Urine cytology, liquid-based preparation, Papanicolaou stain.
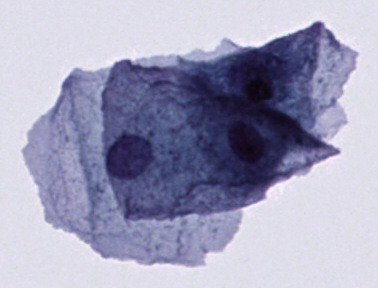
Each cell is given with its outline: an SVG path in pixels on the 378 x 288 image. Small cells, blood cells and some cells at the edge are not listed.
1. Superficial squamous cell: d="M319 22L302 26L276 41L243 46L224 58L180 55L178 85L195 146L210 165L212 175L237 197L268 186L276 179L282 161L308 135L318 116L340 98L347 75L354 69L356 53L346 50L342 43L336 41L332 32Z"
2. Superficial squamous cell: d="M105 82L100 105L102 163L115 207L128 220H170L190 214L223 213L258 204L267 198V190L292 176H304L312 164L342 152L310 134L293 118L260 100L220 91L198 73H187L173 67H147L128 59H119L113 64Z"
3. Superficial squamous cell: d="M348 114L339 102L319 87L309 71L273 55L239 47L228 39L208 54L195 51L181 56L143 58L104 68L74 69L70 72L55 107L31 128L22 157L45 204L48 226L59 229L66 235L77 236L91 252L102 258L131 262L143 268L158 266L197 269L207 263L211 253L225 252L236 240L250 193L291 154L319 149L346 123Z"
In this view: 3 superficial squamous cells.